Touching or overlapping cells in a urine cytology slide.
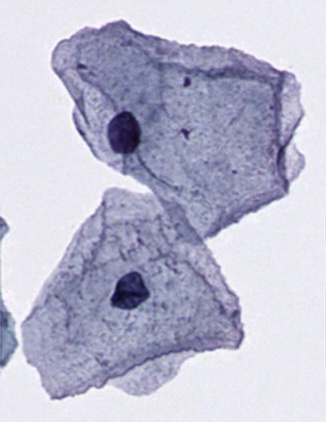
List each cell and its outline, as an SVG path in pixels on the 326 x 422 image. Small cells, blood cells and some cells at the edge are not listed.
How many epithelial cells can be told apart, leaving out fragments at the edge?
Cells identified: 2 superficial squamous cells.
- d="M54 48L51 67L61 77L74 101L73 125L95 157L118 173L147 185L175 227L190 239L204 241L217 235L227 225L285 197L290 183L299 177L305 167L302 155L291 143L295 129L303 118L301 85L291 72L279 71L265 61L237 49L216 45H183L143 34L121 19L96 29H79L74 36L61 41Z": superficial squamous cell
- d="M178 203L147 193H134L121 187H110L102 195L98 209L77 229L62 260L40 289L21 327L24 357L38 370L41 383L50 398L68 399L107 385H114L136 397L150 395L170 382L191 354L217 349L233 351L244 341L245 329L239 299L225 283L217 261Z": superficial squamous cell